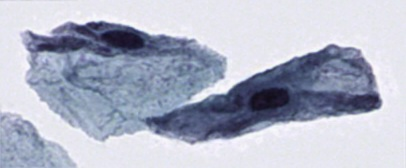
Papanicolaou-stained urine cytology from a healthy person.
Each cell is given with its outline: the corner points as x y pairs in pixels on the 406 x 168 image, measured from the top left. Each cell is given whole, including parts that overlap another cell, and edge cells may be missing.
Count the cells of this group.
In this view: 2 superficial squamous cells.
- [23 33 23 44 29 57 29 69 25 78 28 85 61 118 95 140 107 140 110 136 142 131 159 116 187 104 220 80 227 69 227 62 221 54 191 38 145 34 128 26 117 26 103 20 83 24 67 22 43 36 32 32]: superficial squamous cell
- [383 100 377 88 375 74 360 50 353 46 331 44 252 76 226 94 212 94 196 104 181 106 173 112 149 118 146 126 163 138 187 144 200 144 211 140 231 140 247 136 281 122 378 110]: superficial squamous cell